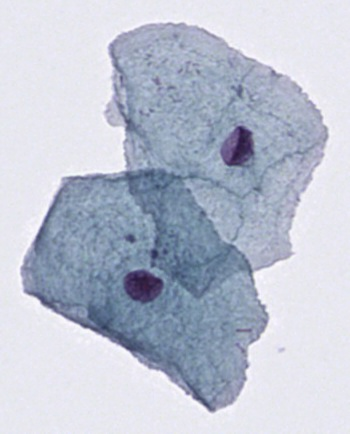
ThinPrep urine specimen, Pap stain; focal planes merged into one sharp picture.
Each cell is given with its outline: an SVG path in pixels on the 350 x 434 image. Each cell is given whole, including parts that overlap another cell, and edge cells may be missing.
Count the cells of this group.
In this view: 2 superficial squamous cells.
1. Superficial squamous epithelial cell: d="M149 23L125 32L111 41L109 59L114 67L115 95L109 107V116L115 123L125 127L123 155L127 165L125 175L129 191L136 202L157 222V259L186 288L204 293L221 279L242 271L267 268L291 255L293 249L289 240V229L299 199L323 159L329 133L323 125L319 109L294 80L243 56L229 47L223 39L201 27L185 23Z"
2. Superficial squamous epithelial cell: d="M64 178L44 223L23 259L21 283L25 293L39 299L51 311L125 348L147 368L163 371L176 386L209 410L219 411L234 402L244 388L249 366V346L261 337L269 321V313L257 297L251 277V266L241 251L225 243L217 234L187 185L159 169H129L123 173H93Z"